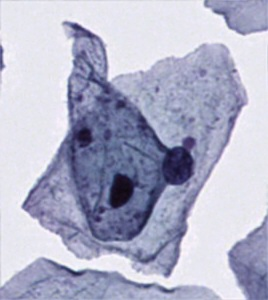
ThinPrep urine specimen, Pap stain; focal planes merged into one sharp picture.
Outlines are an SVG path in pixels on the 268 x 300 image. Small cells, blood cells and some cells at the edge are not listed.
- d="M65 19L59 26L68 37L71 69L69 93L72 120L67 142L69 181L89 236L99 244H108L142 233L169 193L175 166L164 142L127 110L114 92L108 74L107 42L88 26Z": superficial squamous epithelial cell
- d="M231 49L223 42L215 43L210 47L161 61L142 73L112 81L69 131L47 173L23 204L24 214L55 233L79 258L95 259L124 254L134 259L145 273L164 279L171 278L185 250L189 223L197 203L223 157L236 123L248 102L249 87L236 65Z": superficial squamous epithelial cell
Cells identified: 2 superficial squamous cells.